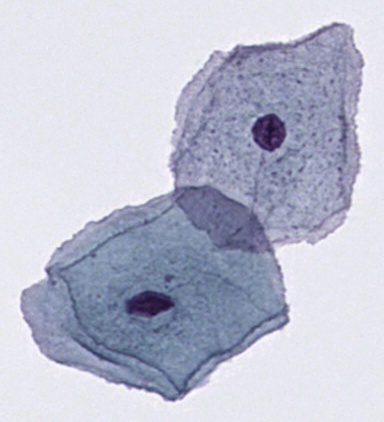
Urine cytology, liquid-based preparation, Papanicolaou stain.
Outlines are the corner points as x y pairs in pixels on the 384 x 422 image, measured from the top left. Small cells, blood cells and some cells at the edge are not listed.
Superficial squamous epithelial cell at [350 25 331 23 306 37 288 43 238 45 229 53 217 51 180 93 174 112 175 127 170 139 172 154 168 159 168 167 176 185 174 198 182 211 207 231 218 246 242 251 270 251 292 243 318 243 346 221 352 203 353 185 360 170 356 112 364 67 362 53 355 47 354 31]
Superficial squamous epithelial cell at [264 229 249 208 218 191 216 187 183 185 169 195 151 199 140 207 124 207 85 226 54 251 48 261 45 278 22 292 20 309 32 331 33 339 50 360 92 373 110 383 156 393 168 401 180 401 190 391 207 384 213 370 220 364 246 351 266 334 280 330 289 321 290 313 284 296 280 263]
2 superficial squamous cells.